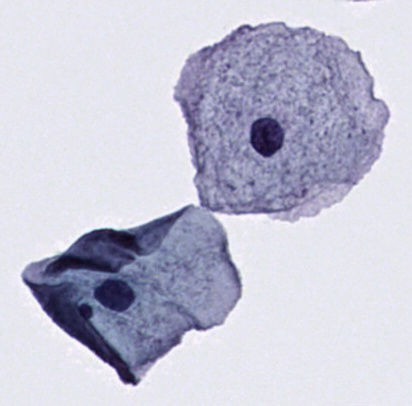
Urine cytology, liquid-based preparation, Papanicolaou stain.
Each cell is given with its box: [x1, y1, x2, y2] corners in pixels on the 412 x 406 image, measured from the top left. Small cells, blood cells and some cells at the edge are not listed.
Superficial squamous cells: [174, 21, 390, 223]; [22, 205, 242, 385]
In this view: 2 superficial squamous cells.